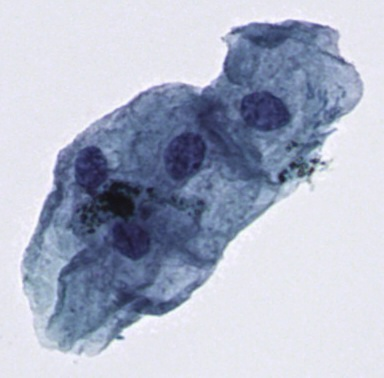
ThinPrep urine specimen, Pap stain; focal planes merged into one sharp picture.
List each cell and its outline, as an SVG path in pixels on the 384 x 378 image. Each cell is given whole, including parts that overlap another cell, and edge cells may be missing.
- d="M295 19L274 25L248 23L228 32L224 37L228 51L222 74L201 93L198 104L202 131L210 143L212 157L223 174L237 181L263 183L280 199L291 194L299 182L313 172L316 157L336 121L356 107L364 91L357 71L340 57L338 32L330 27Z": superficial squamous cell
- d="M209 90L200 82L180 80L150 89L110 109L75 132L58 151L54 161L57 185L71 198L90 203L143 192L152 183L171 140L183 127L204 114L210 97Z": superficial squamous cell
- d="M187 99L149 112L130 126L117 147L119 174L128 218L133 229L158 252L173 260L195 267H212L241 231L256 207L265 175L255 129L250 117L242 108L220 100Z": superficial squamous cell
- d="M73 184L59 202V220L67 240L69 257L82 273L118 300L145 315L163 318L179 310L180 305L215 274L220 259L218 244L150 183L130 175L100 173L88 175Z": superficial squamous cell
- d="M201 223L184 218L165 205L136 201L123 207L89 244L60 263L54 300L44 323V331L51 343L62 350L78 349L87 334L116 306L151 287L171 256L198 235L202 228Z": superficial squamous cell
- d="M59 187L44 199L27 240V294L33 307L40 339L46 346L58 353L97 356L102 349L126 337L145 319L152 301L150 274L130 222L122 211L90 188Z": superficial squamous cell
Cells identified: 6 superficial squamous cells.